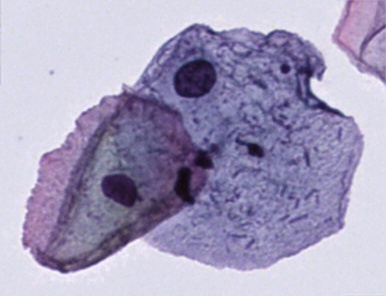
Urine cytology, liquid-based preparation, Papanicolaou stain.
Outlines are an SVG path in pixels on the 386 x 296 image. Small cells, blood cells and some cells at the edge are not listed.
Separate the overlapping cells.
2 superficial squamous cells.
1. Superficial squamous epithelial cell: d="M195 24L166 41L153 56L135 87L123 91L111 101L107 110L105 130L119 170L127 176L141 197L142 236L149 245L159 251L197 260L216 268L260 270L333 235L345 226L349 192L355 169L363 154V137L355 122L317 98L312 92L311 80L319 78L325 70L323 56L312 43L285 30L261 34L245 28H233L226 32H217L205 24Z"
2. Superficial squamous epithelial cell: d="M167 104L137 90H125L118 96H106L97 107L82 113L75 130L67 136L61 147L41 156L39 175L29 194L21 235L24 248L41 266L59 272H78L115 254L125 244L143 237L194 201L207 176L209 157L196 149L182 120Z"